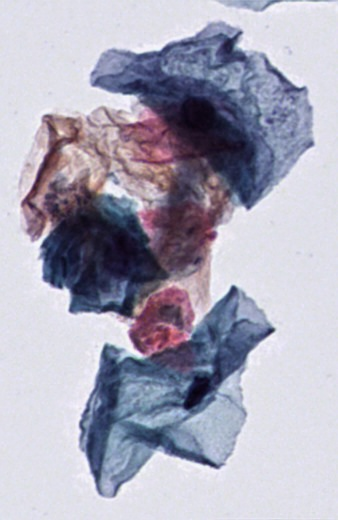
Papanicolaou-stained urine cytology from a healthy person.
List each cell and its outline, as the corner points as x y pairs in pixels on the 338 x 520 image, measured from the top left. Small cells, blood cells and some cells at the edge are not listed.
1. Superficial squamous cell: [103 52 89 78 94 87 109 94 137 96 172 132 177 143 178 160 205 160 212 172 226 184 234 199 245 208 253 208 293 168 301 154 315 144 313 110 305 88 286 79 261 51 243 50 239 45 241 31 225 22 214 22 195 36 167 44 163 50 157 52]
2. Superficial squamous cell: [90 192 67 218 53 228 42 244 43 280 54 288 66 288 71 291 71 312 74 314 112 314 121 321 129 322 136 317 146 300 167 284 167 274 148 242 134 204 125 198 98 191]
3. Superficial squamous cell: [239 289 230 289 213 306 212 311 203 316 193 337 186 342 157 354 150 354 143 360 130 356 113 344 107 344 103 348 97 384 79 424 79 446 90 462 95 484 101 495 113 496 119 486 144 465 153 450 217 470 224 466 235 448 247 415 239 383 241 374 254 348 273 331 272 323 266 319 261 308]
In this view: 3 superficial squamous cells.